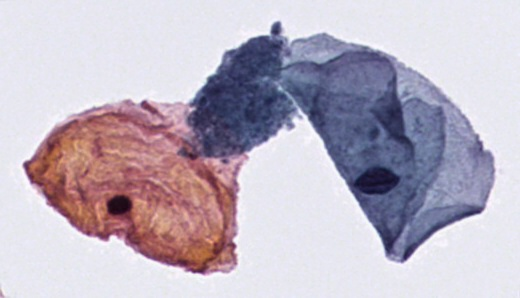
Touching or overlapping cells in a urine cytology slide.
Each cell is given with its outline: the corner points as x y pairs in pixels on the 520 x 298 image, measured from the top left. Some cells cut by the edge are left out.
Superficial squamous epithelial cell at [271 35 253 37 222 55 218 70 198 91 190 108 190 128 204 154 210 157 233 157 242 154 291 125 296 111 294 101 278 85 286 54 286 41]
Superficial squamous epithelial cell at [298 40 290 47 280 74 280 83 296 99 322 137 337 171 379 233 384 252 390 261 404 263 438 230 483 211 494 183 494 157 484 147 470 121 436 85 408 66 398 63 394 57 369 47 342 43 327 38 326 35]
Superficial squamous epithelial cell at [25 163 25 174 45 202 85 235 97 239 118 239 147 259 197 275 231 273 238 265 238 175 246 163 246 152 226 129 212 121 206 113 197 111 186 103 134 103 125 99 87 109 53 128 38 145 36 153]
Cells identified: 3 superficial squamous cells.